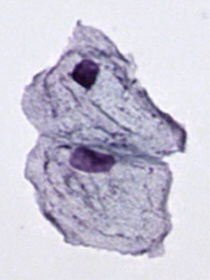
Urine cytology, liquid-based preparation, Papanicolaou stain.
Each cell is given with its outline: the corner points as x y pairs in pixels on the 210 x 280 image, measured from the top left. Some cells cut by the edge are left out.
Superficial squamous epithelial cell at [23 92 21 107 38 131 55 138 101 148 131 162 157 160 181 152 187 146 184 128 149 98 146 89 137 80 135 60 119 52 101 30 83 22 75 24 69 44 54 67 34 77]
Superficial squamous epithelial cell at [42 133 25 160 25 176 35 189 35 201 41 214 59 230 63 238 73 246 89 246 129 256 163 256 163 240 173 226 169 214 169 193 173 176 169 166 159 157 141 150 127 134 67 136 54 132]
2 superficial squamous cells.